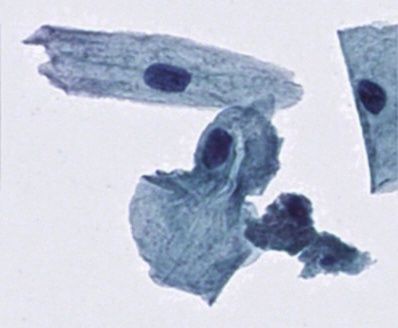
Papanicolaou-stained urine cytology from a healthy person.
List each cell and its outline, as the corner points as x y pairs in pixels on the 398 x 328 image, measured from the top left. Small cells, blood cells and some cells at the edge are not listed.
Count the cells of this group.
Cells identified: 3 superficial squamous cells.
Superficial squamous epithelial cell at [25 39 29 44 43 47 49 55 40 67 40 74 51 84 73 96 118 98 149 106 200 110 252 108 263 116 271 116 277 108 292 106 303 97 302 88 291 73 279 66 179 36 138 32 107 34 60 26 41 26 35 34]
Superficial squamous epithelial cell at [384 22 343 28 338 32 361 124 369 166 369 191 372 194 389 194 397 189 397 28]
Superficial squamous epithelial cell at [274 94 258 99 248 107 237 107 219 113 196 143 195 170 193 173 177 169 171 173 156 171 153 175 140 176 129 207 128 226 137 254 148 265 148 275 158 286 193 293 210 307 228 287 235 272 260 259 266 232 259 209 254 203 245 202 245 197 262 195 280 171 279 154 283 139 279 138 272 125]